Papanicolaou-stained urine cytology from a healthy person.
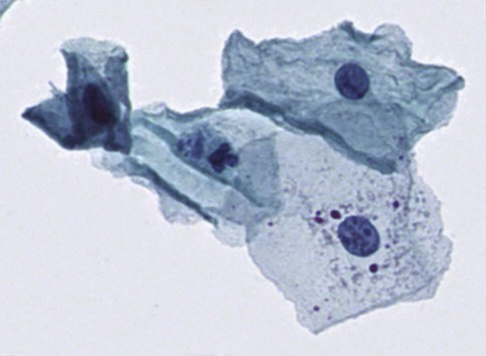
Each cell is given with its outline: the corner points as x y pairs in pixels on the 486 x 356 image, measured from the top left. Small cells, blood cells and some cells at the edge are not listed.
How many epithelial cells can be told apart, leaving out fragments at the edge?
4 superficial squamous cells.
- [230 33 221 56 221 81 225 92 221 99 223 109 253 110 264 114 286 130 321 136 350 161 371 166 381 172 403 172 414 167 413 146 423 135 441 128 451 120 457 106 457 94 465 88 461 76 448 66 415 62 411 57 413 48 403 28 396 24 384 24 371 32 360 32 346 20 335 28 303 40 278 38 256 44 239 30]: superficial squamous epithelial cell
- [73 38 65 40 59 47 67 64 66 93 63 96 52 97 37 106 31 106 23 112 23 118 65 149 94 150 99 146 107 146 111 136 127 121 131 105 127 74 129 56 119 44 108 40]: superficial squamous epithelial cell
- [112 129 102 151 95 156 96 164 115 176 129 178 139 186 155 192 159 196 162 214 171 224 191 226 207 222 213 226 221 242 231 246 245 246 274 219 283 206 281 166 275 143 277 133 270 121 214 108 176 112 162 102 155 102 135 110]: superficial squamous epithelial cell
- [381 106 341 104 322 118 291 112 278 119 281 129 277 134 247 144 239 155 235 186 247 194 257 207 257 214 249 224 247 249 257 267 294 303 298 321 309 332 319 334 345 320 397 302 430 299 436 294 451 262 453 246 451 240 443 234 443 217 439 202 429 186 418 176 410 147 391 135 392 114]: superficial squamous epithelial cell